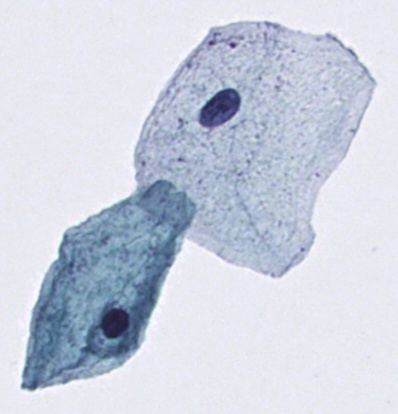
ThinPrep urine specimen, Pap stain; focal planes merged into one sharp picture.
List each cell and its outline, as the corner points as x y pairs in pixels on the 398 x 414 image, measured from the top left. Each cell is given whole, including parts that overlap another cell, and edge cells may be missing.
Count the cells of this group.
Cells identified: 2 superficial squamous cells.
Superficial squamous epithelial cell at [239 21 209 31 200 45 178 66 160 93 135 147 133 165 139 189 133 198 141 209 161 225 180 235 187 235 193 243 205 247 223 260 249 267 269 277 281 277 307 257 315 241 311 225 315 198 351 145 373 95 375 81 357 55 331 33 311 35 275 23]
Superficial squamous epithelial cell at [186 194 166 181 155 181 141 187 129 199 65 231 59 257 46 271 33 310 25 369 21 379 24 390 37 391 42 387 62 385 75 379 99 377 115 370 134 356 145 339 147 324 158 303 161 288 183 245 183 235 195 213 195 207]